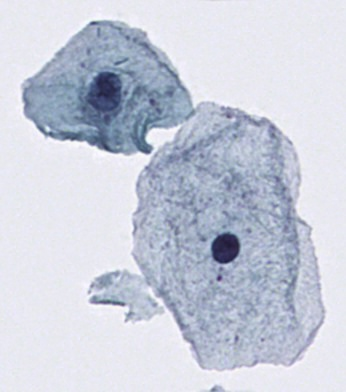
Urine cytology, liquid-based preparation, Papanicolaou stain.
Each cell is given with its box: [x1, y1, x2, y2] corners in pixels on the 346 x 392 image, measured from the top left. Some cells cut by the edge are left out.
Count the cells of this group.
Cells identified: 2 superficial squamous cells.
Superficial squamous cells: [21, 20, 193, 154]; [133, 102, 325, 370]